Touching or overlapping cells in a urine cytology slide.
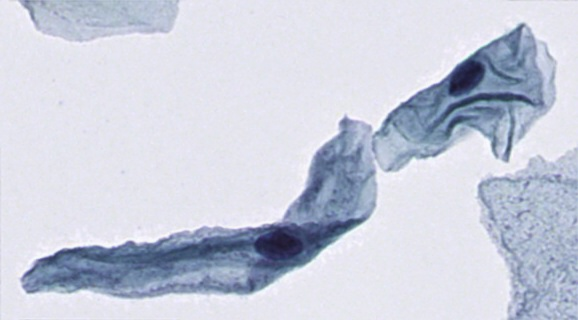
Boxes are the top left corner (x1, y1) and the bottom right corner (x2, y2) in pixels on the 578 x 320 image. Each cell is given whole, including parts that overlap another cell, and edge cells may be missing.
Superficial squamous cells: x1=373, y1=22, x2=557, y2=172; x1=19, y1=114, x2=378, y2=302
Cells identified: 2 superficial squamous cells.